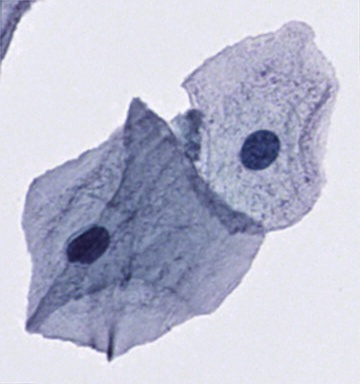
Urine cytology, liquid-based preparation, Papanicolaou stain.
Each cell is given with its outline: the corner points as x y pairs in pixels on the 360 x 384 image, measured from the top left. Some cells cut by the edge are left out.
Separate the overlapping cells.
In this view: 2 superficial squamous cells.
Superficial squamous epithelial cell at [303 22 289 22 270 34 258 34 240 40 208 58 184 80 184 90 192 102 192 108 178 114 172 121 180 160 200 199 227 227 238 232 271 232 289 227 310 212 326 183 324 154 330 119 338 98 338 80 334 66 317 49 312 28]
Superficial squamous epithelial cell at [140 98 132 100 128 118 102 146 48 171 30 184 22 216 22 228 28 252 32 257 32 278 24 324 29 334 41 334 53 340 65 340 102 352 109 360 116 360 135 347 160 338 170 328 192 316 214 312 239 285 254 262 266 234 260 224 222 202 199 174 186 146 169 125]